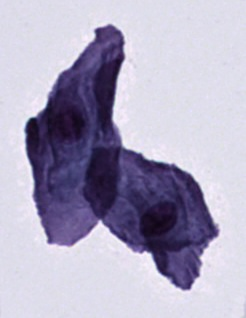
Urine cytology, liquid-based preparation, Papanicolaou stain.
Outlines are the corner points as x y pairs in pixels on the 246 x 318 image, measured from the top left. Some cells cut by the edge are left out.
1. Superficial squamous cell: [111 25 99 28 93 43 71 68 57 77 44 109 27 123 26 149 33 169 33 201 47 241 53 245 75 245 81 241 109 209 117 192 121 139 113 123 113 107 117 96 119 70 123 63 123 35]
2. Superficial squamous cell: [103 132 86 169 84 196 99 219 122 242 135 251 152 254 158 269 179 289 191 289 201 273 201 257 205 247 219 234 219 225 205 205 201 187 180 167 171 163 151 161 143 155 123 149 117 131]
In this view: 2 superficial squamous cells.